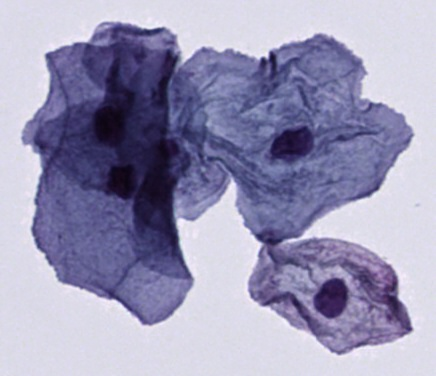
ThinPrep urine specimen, Pap stain; focal planes merged into one sharp picture.
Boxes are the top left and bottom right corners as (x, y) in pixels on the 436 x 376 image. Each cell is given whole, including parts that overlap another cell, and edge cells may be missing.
1. Superficial squamous epithelial cell: (20, 22), (180, 196)
2. Superficial squamous epithelial cell: (174, 34), (414, 244)
3. Superficial squamous epithelial cell: (32, 96), (230, 326)
4. Superficial squamous epithelial cell: (248, 238), (412, 354)
4 superficial squamous cells.